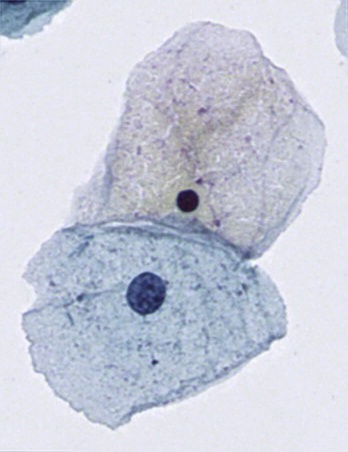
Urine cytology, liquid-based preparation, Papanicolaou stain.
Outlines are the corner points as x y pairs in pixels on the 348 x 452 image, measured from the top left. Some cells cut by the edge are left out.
1. Superficial squamous epithelial cell: [196 22 178 31 166 44 146 56 128 76 122 116 102 162 90 181 73 194 70 212 74 226 86 234 124 231 147 236 177 236 190 242 224 248 236 257 252 262 261 257 298 218 305 200 320 184 326 134 319 118 299 95 287 74 264 56 261 46 251 33 226 28 214 22]
2. Superficial squamous epithelial cell: [24 272 25 281 36 290 34 306 22 317 22 329 30 344 30 356 35 370 72 408 108 428 120 428 142 410 181 402 232 378 252 358 283 338 288 330 286 306 270 276 236 254 217 235 201 230 180 230 162 224 74 224 66 226 46 240]
2 superficial squamous cells.